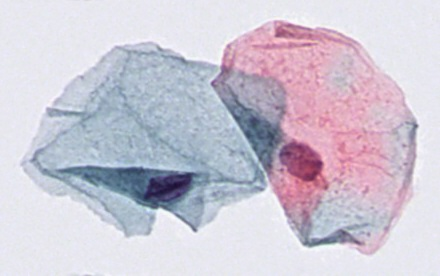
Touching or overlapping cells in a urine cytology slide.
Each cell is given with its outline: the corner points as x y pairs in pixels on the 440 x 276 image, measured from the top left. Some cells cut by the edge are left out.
- [228 42 222 50 220 67 212 80 212 87 256 152 268 176 268 182 284 210 285 218 302 244 348 244 362 254 378 252 414 194 418 124 398 84 377 69 361 45 330 28 312 28 272 20]: superficial squamous epithelial cell
- [113 48 94 68 73 79 42 116 32 148 22 161 22 168 39 187 52 196 68 196 82 202 99 218 118 226 128 236 147 235 154 225 152 211 166 210 192 229 201 230 210 224 224 207 258 195 268 188 270 174 278 164 284 140 282 120 286 114 286 93 277 81 261 74 238 72 200 60 189 60 176 51 161 48 153 42]: superficial squamous epithelial cell
In this view: 2 superficial squamous cells.